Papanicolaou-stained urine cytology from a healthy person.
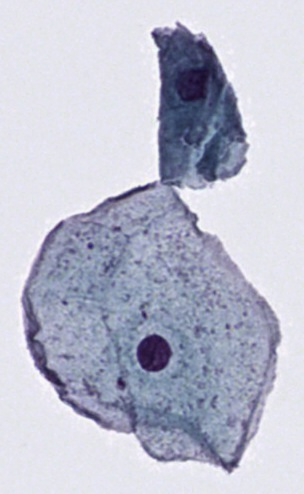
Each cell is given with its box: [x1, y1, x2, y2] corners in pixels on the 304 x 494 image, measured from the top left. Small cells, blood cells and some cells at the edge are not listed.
Superficial squamous epithelial cell at [154, 25, 248, 189]
Superficial squamous epithelial cell at [22, 181, 282, 473]
2 superficial squamous cells.